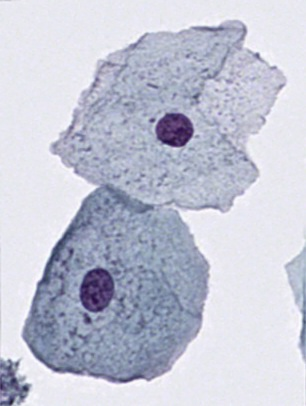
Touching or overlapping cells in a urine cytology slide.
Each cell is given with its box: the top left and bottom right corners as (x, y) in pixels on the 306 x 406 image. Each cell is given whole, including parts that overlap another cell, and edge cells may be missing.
Superficial squamous epithelial cell at (51, 19), (285, 211)
Superficial squamous epithelial cell at (21, 185), (211, 383)
In this view: 2 superficial squamous cells.